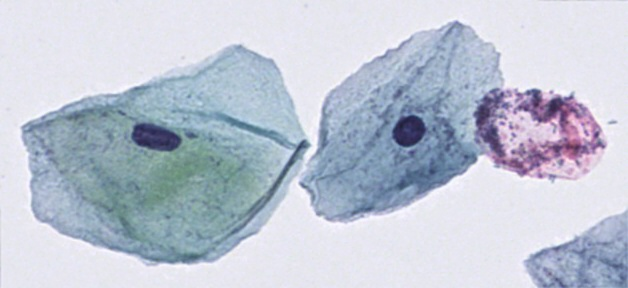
Papanicolaou-stained urine cytology from a healthy person.
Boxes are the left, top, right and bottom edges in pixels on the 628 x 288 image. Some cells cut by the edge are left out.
Superficial squamous cells: left=300, top=22, right=504, bottom=222; left=20, top=44, right=310, bottom=264
Cells identified: 2 superficial squamous cells.